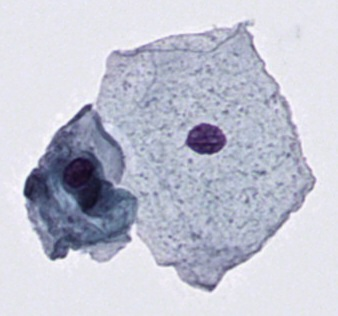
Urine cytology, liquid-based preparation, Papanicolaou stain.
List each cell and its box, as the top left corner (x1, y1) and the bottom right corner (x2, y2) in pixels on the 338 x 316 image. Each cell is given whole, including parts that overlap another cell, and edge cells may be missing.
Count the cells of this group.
In this view: 2 superficial squamous cells.
Superficial squamous cells: x1=95, y1=24, x2=315, y2=292; x1=23, y1=106, x2=137, y2=262